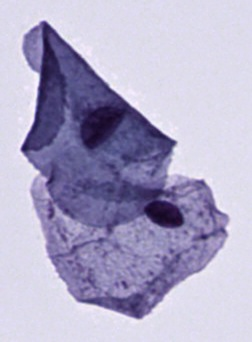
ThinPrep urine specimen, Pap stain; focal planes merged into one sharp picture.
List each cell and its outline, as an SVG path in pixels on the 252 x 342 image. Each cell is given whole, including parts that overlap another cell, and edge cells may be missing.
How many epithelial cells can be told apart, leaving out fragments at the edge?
Cells identified: 2 superficial squamous cells.
Superficial squamous cell at d="M43 21L26 33L22 44L26 61L40 77L34 122L22 144V155L40 171L51 195L70 217L95 227H113L124 223L141 212L162 187L176 144L110 89L51 25Z"
Superficial squamous cell at d="M69 153L46 174L35 179L32 184V196L44 233L46 252L55 271L76 301L106 307L134 319H141L158 305L169 290L206 267L225 245L230 221L215 205L210 188L202 179L186 175H168L150 161L125 159L113 153Z"